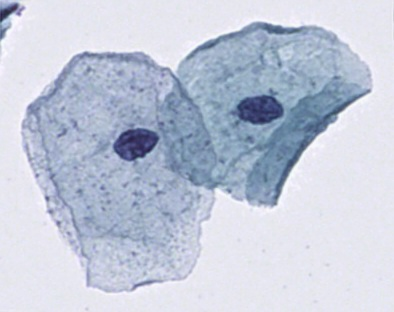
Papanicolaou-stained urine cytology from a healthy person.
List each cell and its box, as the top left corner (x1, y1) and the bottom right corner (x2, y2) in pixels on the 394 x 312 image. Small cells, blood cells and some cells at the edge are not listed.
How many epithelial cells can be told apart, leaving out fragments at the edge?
In this view: 2 superficial squamous cells.
1. Superficial squamous epithelial cell: x1=159, y1=22, x2=373, y2=208
2. Superficial squamous epithelial cell: x1=21, y1=52, x2=219, y2=292